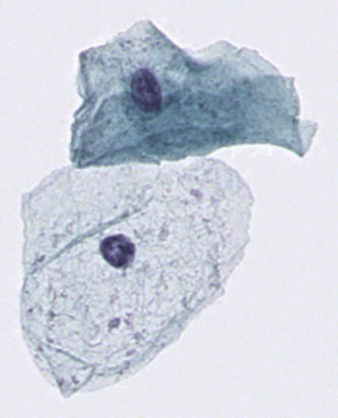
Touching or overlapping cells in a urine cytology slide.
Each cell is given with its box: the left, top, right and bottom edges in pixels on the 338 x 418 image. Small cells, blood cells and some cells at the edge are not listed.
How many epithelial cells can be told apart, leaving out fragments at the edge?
2 superficial squamous cells.
Superficial squamous cells: left=69, top=19, right=317, bottom=169; left=19, top=157, right=253, bottom=397